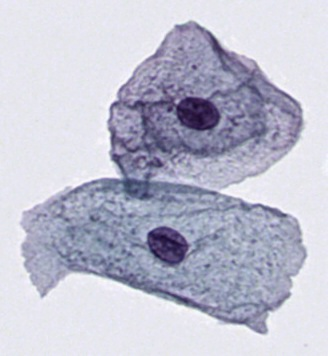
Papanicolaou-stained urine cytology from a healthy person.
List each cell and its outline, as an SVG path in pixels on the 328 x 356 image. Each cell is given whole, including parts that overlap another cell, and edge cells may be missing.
- d="M301 106L295 99L275 87L253 60L220 45L200 24L186 22L169 31L157 51L134 70L132 78L124 84L116 102L110 106L107 129L110 133L111 160L131 192L141 198H159L201 190H222L244 178L260 175L292 150L304 128Z": superficial squamous epithelial cell
- d="M20 218V224L26 232L22 243V257L26 271L40 296L48 294L70 272L95 274L144 290L174 304L210 314L224 324L248 326L261 334L268 331L269 313L278 310L292 294V279L300 272L308 256L299 222L290 214L272 206L248 204L240 198L210 192L190 184L99 178L56 193L40 205L26 210Z": superficial squamous epithelial cell
2 superficial squamous cells.